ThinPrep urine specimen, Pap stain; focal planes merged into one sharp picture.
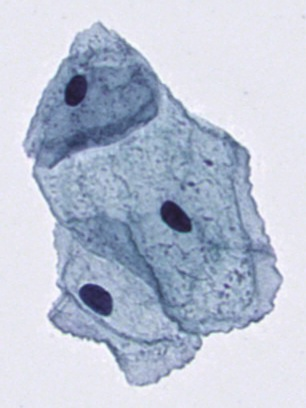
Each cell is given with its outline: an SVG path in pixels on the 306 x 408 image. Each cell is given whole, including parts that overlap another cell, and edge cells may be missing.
1. Superficial squamous epithelial cell: d="M103 22H97L76 36L68 56L59 64V70L43 92L23 142V150L35 162L55 164L85 148L111 144L147 124L158 112L165 92L163 84L157 80L141 54Z"
2. Superficial squamous epithelial cell: d="M82 70L73 88L53 106L33 166L36 185L51 210L93 255L150 287L160 299L166 314L182 331L196 336H209L212 332L224 334L271 314L275 308L279 274L262 217L250 194L252 156L249 151L235 142L221 124L189 112L183 103L172 96L159 78L141 66L91 65Z"
3. Superficial squamous epithelial cell: d="M60 221L53 234L55 249L59 254V297L49 310V322L66 334L106 346L128 382L135 386H148L159 382L193 360L200 350L204 336L199 316L188 303L163 284L138 247L128 224L107 214H86Z"
3 superficial squamous cells.